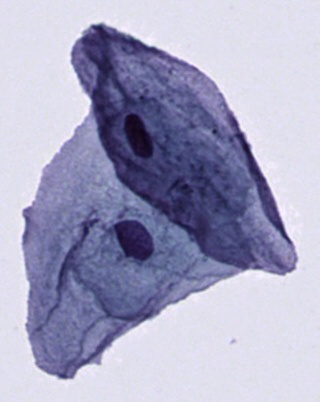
Papanicolaou-stained urine cytology from a healthy person.
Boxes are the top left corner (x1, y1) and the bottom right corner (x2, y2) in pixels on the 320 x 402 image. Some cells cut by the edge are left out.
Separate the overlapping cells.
2 superficial squamous cells.
Superficial squamous cells: x1=70, y1=23, x2=298, y2=275; x1=22, y1=99, x2=256, y2=379